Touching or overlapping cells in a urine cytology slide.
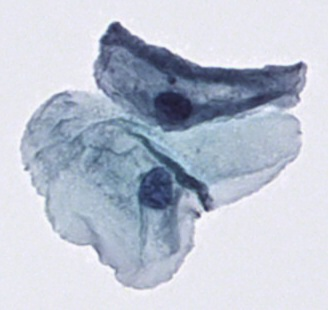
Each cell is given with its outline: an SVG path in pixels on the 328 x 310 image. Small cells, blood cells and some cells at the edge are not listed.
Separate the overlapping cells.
Cells identified: 2 superficial squamous cells.
- d="M94 61V79L101 92L144 124L160 127L171 133H182L209 121L242 117L263 107L289 111L300 99L308 72L302 63L272 65L262 69H220L194 65L164 48L142 41L119 23L112 24L102 35L98 57Z": superficial squamous epithelial cell
- d="M20 142V156L24 167L45 200L49 221L56 232L68 242L94 248L103 264L121 276L130 287L149 290L168 284L180 274L190 254L196 223L204 213L217 209L225 210L241 203L282 175L297 161L300 155L301 133L298 122L281 111L178 108L109 91L67 89L52 95L33 114Z": superficial squamous epithelial cell